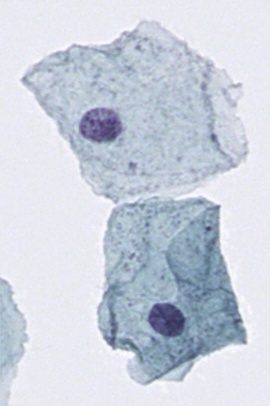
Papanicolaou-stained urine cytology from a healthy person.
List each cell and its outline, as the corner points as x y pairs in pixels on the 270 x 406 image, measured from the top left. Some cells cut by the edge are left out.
1. Superficial squamous cell: [155 21 141 21 137 27 106 45 75 45 52 53 25 71 21 80 35 94 41 107 57 124 59 133 78 156 83 179 97 195 116 203 137 203 149 197 174 197 185 194 239 166 249 155 248 139 237 113 243 87]
2. Superficial squamous cell: [208 199 152 197 134 203 123 203 114 209 109 218 103 241 105 291 97 307 97 324 110 347 131 354 127 371 133 380 142 385 163 379 177 382 189 373 198 359 227 345 243 345 247 341 247 329 239 313 235 291 219 243 219 207]
2 superficial squamous cells.